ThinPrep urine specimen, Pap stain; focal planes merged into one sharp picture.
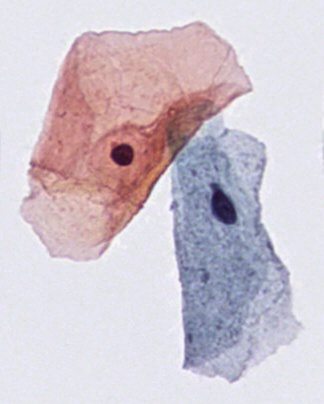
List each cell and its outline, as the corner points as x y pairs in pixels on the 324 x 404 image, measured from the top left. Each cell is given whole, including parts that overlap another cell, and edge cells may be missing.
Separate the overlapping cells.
In this view: 2 superficial squamous cells.
- [208 25 194 22 170 30 84 32 73 42 54 82 42 130 30 155 30 192 20 204 20 216 30 224 46 250 54 257 91 262 105 253 115 235 123 231 138 214 156 182 162 178 175 157 192 142 203 125 212 118 218 118 228 104 251 90 252 82 237 60 235 50]: superficial squamous epithelial cell
- [201 96 181 102 166 112 160 120 160 133 172 158 170 212 178 278 182 288 184 368 200 376 216 376 236 382 280 346 292 342 302 326 292 312 292 290 288 270 277 256 262 223 260 187 268 162 266 148 258 139 239 130 226 128 221 120 221 108 216 97]: superficial squamous epithelial cell